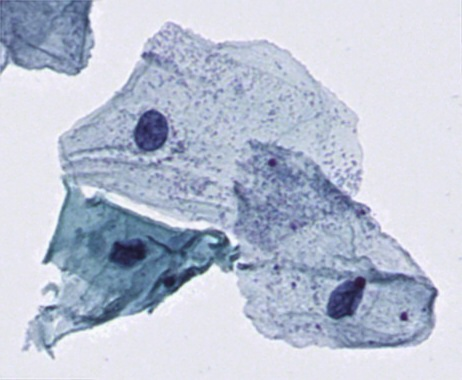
Urine cytology, liquid-based preparation, Papanicolaou stain.
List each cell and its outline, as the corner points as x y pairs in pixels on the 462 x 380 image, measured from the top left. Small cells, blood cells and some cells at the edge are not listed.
1. Superficial squamous epithelial cell: [3 0 1 46 5 61 29 70 45 68 67 76 77 76 85 70 95 45 95 34 91 29 91 0]
2. Superficial squamous epithelial cell: [57 146 59 160 69 181 101 188 173 220 221 228 240 241 263 250 273 249 289 232 309 225 326 212 348 203 357 193 363 178 363 150 357 138 359 119 356 113 319 84 287 50 267 40 209 42 174 22 165 23 158 33 146 41 138 64 123 88 105 105 72 125 59 138]
3. Superficial squamous epithelial cell: [246 149 239 159 235 179 237 222 233 233 243 251 235 264 240 292 245 298 244 314 258 332 267 338 283 340 297 348 404 348 416 346 427 339 435 326 437 290 410 255 384 233 368 207 351 201 337 190 323 170 305 155 269 146 253 146]
4. Superficial squamous epithelial cell: [45 260 48 264 57 266 64 274 57 300 64 328 82 330 125 314 153 310 165 298 225 256 231 249 231 242 225 234 215 230 180 228 144 217 111 202 101 194 90 196 70 182 57 230]
4 superficial squamous cells.